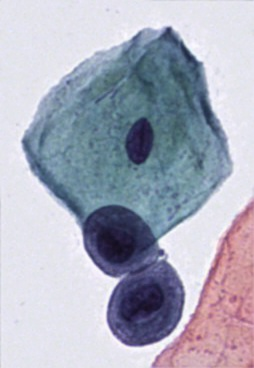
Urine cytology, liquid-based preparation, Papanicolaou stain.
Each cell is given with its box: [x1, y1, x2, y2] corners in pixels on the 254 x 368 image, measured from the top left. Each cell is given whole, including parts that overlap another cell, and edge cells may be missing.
- [21, 28, 233, 236]: superficial squamous cell
- [83, 206, 163, 278]: urothelial cell
- [107, 260, 185, 346]: urothelial cell
Cells identified: 2 urothelial cells and 1 superficial squamous cell.